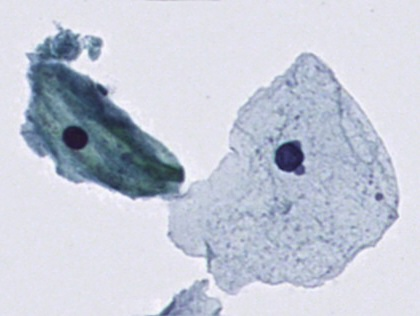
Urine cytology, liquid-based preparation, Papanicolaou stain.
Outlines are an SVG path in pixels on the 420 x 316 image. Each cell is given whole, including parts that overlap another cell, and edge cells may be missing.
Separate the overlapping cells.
In this view: 2 superficial squamous cells.
- d="M30 65L28 82L32 93L20 132L36 154L54 161L56 171L61 177L76 183L99 184L136 200L162 198L167 202H174L180 197L186 176L174 154L165 145L142 132L127 113L112 102L104 87L60 62L36 60Z": superficial squamous epithelial cell
- d="M312 52L300 55L284 74L270 86L258 90L245 103L230 131L229 153L211 176L194 182L170 203L169 239L188 256L203 258L215 284L229 296H236L252 282H286L302 288H318L339 275L358 252L377 243L389 225L398 218V186L385 146L352 96L343 89L331 69Z": superficial squamous epithelial cell